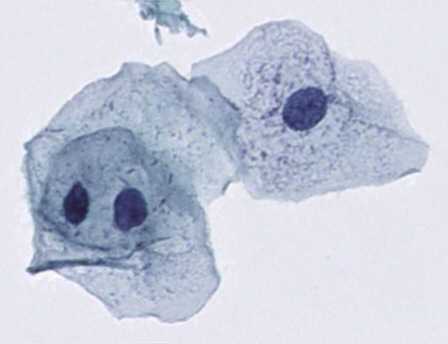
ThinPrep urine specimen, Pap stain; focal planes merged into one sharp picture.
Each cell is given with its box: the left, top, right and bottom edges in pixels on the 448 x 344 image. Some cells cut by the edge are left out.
Superficial squamous cells: left=190, top=20, right=428, bottom=202; left=23, top=63, right=244, bottom=274; left=41, top=127, right=219, bottom=324
Cells identified: 3 superficial squamous cells.